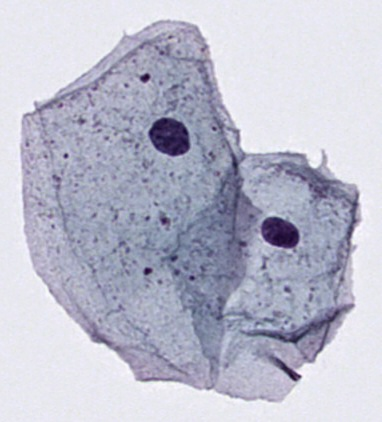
Urine cytology, liquid-based preparation, Papanicolaou stain.
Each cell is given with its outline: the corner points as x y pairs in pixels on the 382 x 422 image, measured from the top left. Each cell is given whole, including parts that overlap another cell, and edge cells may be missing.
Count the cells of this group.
In this view: 2 superficial squamous cells.
1. Superficial squamous cell: [164 19 155 21 135 35 123 38 109 55 105 55 85 75 53 98 41 102 23 118 21 164 25 239 29 245 33 267 57 303 83 327 91 340 115 351 129 365 137 380 187 383 196 389 213 389 217 383 219 354 225 336 225 310 229 299 241 284 247 268 245 252 237 232 239 213 243 207 243 182 239 167 241 137 239 129 225 109 217 87 209 46 202 33 191 23]
2. Superficial squamous cell: [239 151 222 173 208 203 185 225 177 237 171 257 171 268 179 285 181 298 191 312 193 331 198 343 211 363 212 387 223 395 235 399 281 401 299 383 302 367 315 360 322 348 332 341 355 305 353 233 361 223 359 189 351 183 341 182 326 167 311 167 306 157 300 153]